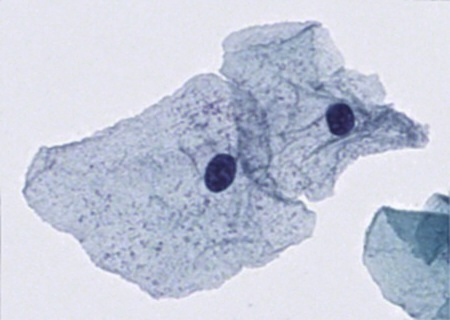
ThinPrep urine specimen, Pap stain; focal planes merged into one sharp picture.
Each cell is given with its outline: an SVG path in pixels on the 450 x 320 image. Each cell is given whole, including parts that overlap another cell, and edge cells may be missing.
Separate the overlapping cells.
In this view: 2 superficial squamous cells.
Superficial squamous cell at d="M233 32L223 40L225 55L221 72L229 86L239 158L255 176L262 178L279 193L289 198L322 202L332 196L338 177L351 162L365 156L426 146L429 140L426 128L388 103L385 88L377 76L347 70L343 65L341 52L335 47L328 31L313 20L279 22Z"
Superficial squamous cell at d="M217 74L194 76L175 94L163 98L139 115L121 120L87 139L61 146L44 147L35 154L27 171L23 198L47 224L75 236L95 266L123 277L156 299L183 298L195 292L214 290L239 270L267 264L285 248L309 237L315 229L316 218L312 211L297 196L282 191L273 177L271 165L275 148L259 100L247 88L230 83Z"